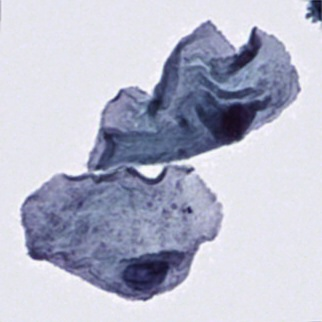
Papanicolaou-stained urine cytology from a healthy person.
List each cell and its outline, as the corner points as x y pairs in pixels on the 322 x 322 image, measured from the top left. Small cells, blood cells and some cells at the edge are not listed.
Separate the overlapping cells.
In this view: 2 superficial squamous cells.
1. Superficial squamous epithelial cell: [288 50 277 37 258 27 251 31 247 43 237 49 226 40 214 22 204 22 194 32 183 37 163 67 161 81 151 96 138 87 127 87 105 105 101 111 99 130 87 167 93 171 106 171 115 165 159 165 169 161 185 161 215 147 237 143 249 131 273 120 298 96 299 75 293 67]
2. Superficial squamous epithelial cell: [223 209 219 199 189 165 167 165 156 179 148 178 130 165 123 165 104 173 58 174 27 199 21 208 21 221 25 229 27 253 33 258 51 262 87 283 111 291 121 298 147 301 156 295 173 291 186 279 199 247 218 235 223 221]